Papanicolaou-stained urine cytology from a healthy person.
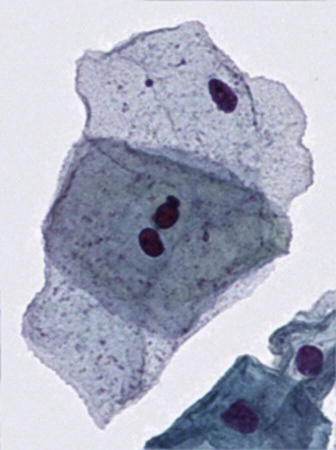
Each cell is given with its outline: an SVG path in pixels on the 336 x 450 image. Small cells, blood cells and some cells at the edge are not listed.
1. Superficial squamous cell: d="M77 60L75 89L77 97L87 108L84 138L121 170L146 181L170 184L188 199L210 200L230 214L287 215L295 198L312 186L315 177L314 159L310 148L304 143L309 114L302 100L275 79L253 77L243 71L224 53L199 21L189 20L142 28L119 42L86 49Z"
2. Superficial squamous cell: d="M42 226V256L53 269L69 282L82 287L91 297L118 313L125 321L164 338H179L186 335L231 286L246 276L281 261L292 252L290 220L258 194L226 184L203 172L191 171L169 158L136 155L119 138L111 136L94 138L76 150L69 162L63 189L48 209Z"
3. Superficial squamous cell: d="M174 147L139 149L113 138L85 142L74 146L66 153L65 162L55 182L49 223L44 232V284L42 290L30 298L22 309L21 335L27 346L84 402L99 430L106 428L129 407L147 396L157 386L184 344L260 289L270 279L275 268L272 215L258 191L232 171L225 173L217 164L190 157Z"
In this view: 3 superficial squamous cells.